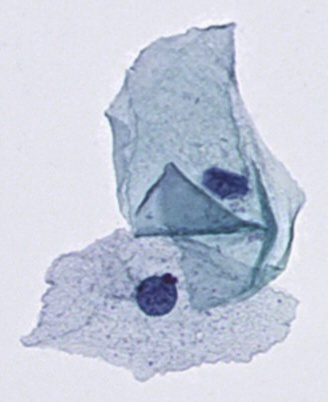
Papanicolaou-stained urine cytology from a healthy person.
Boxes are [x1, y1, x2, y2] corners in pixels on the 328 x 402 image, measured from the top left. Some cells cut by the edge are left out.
Superficial squamous cells: [105, 23, 306, 309]; [22, 167, 298, 381]
2 superficial squamous cells.